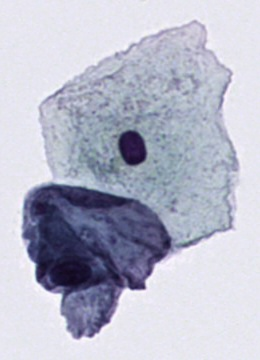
Touching or overlapping cells in a urine cytology slide.
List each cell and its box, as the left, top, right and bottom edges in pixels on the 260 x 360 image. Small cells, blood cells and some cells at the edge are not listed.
Superficial squamous cells: left=38, top=22, right=240, bottom=258; left=22, top=182, right=170, bottom=340
In this view: 2 superficial squamous cells.